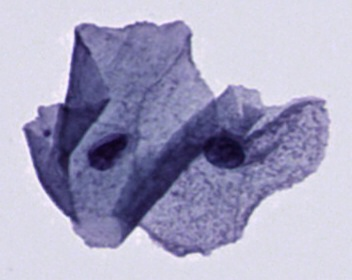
Papanicolaou-stained urine cytology from a healthy person.
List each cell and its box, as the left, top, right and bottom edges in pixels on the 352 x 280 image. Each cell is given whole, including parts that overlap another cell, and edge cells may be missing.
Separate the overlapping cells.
2 superficial squamous cells.
Superficial squamous cells: left=24, top=22, right=220, bottom=248; left=118, top=86, right=330, bottom=256